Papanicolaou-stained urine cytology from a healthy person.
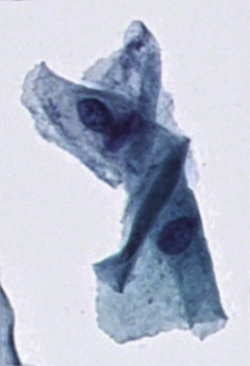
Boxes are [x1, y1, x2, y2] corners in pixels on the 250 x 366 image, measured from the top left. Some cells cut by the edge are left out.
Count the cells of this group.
Cells identified: 2 superficial squamous cells.
Superficial squamous cells: [21, 21, 161, 187]; [93, 133, 227, 345]